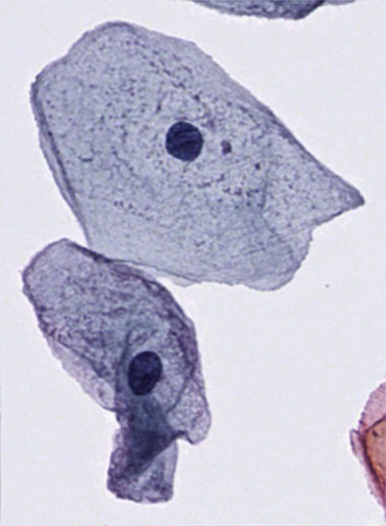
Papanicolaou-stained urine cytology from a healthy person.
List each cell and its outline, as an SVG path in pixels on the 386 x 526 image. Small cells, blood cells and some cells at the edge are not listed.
- d="M39 73L33 82L29 99L37 121L44 157L51 167L59 191L79 220L86 242L93 251L103 257L154 271L179 285L212 281L226 285H247L256 291H274L287 284L309 251L311 233L317 225L333 219L343 211L357 209L363 205V197L358 190L316 160L266 106L236 84L211 57L188 41L165 36L127 21H108L86 32L63 57Z": superficial squamous epithelial cell
- d="M39 251L25 268L23 291L33 305L38 327L49 343L51 353L81 383L83 391L101 407L113 411L127 433L146 449H153L173 439H183L191 445L203 442L211 429V409L205 395L197 331L193 321L186 316L173 295L150 271L131 263L108 259L69 239H58Z": superficial squamous epithelial cell
- d="M125 342L114 372L110 394L108 488L121 499L139 504L159 505L171 501L177 494L186 450L179 434L155 400L137 349L130 342Z": superficial squamous epithelial cell
3 superficial squamous cells.